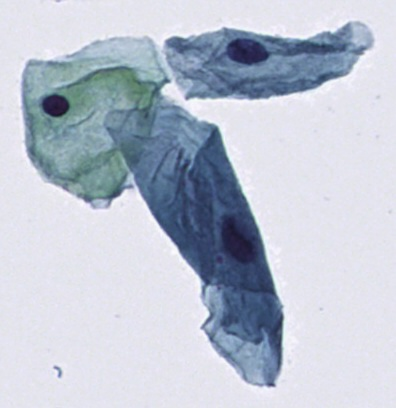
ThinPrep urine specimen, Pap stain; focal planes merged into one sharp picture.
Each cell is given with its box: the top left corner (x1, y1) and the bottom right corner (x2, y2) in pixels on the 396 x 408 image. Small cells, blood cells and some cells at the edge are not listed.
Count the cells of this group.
In this view: 3 superficial squamous cells.
Superficial squamous cells: x1=162, y1=22, x2=374, y2=100; x1=22, y1=38, x2=170, y2=209; x1=104, y1=88, x2=284, y2=388